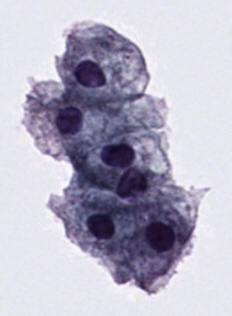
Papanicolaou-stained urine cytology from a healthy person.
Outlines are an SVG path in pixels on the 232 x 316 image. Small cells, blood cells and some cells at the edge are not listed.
- d="M66 30V48L64 54L57 59L56 68L64 82V90L74 104L81 108H118L143 95L150 84V73L139 47L109 26L92 20L80 21Z": superficial squamous epithelial cell
- d="M23 111L26 128L36 148L42 155L53 160L78 159L86 155L115 154L131 150L160 127L162 129L167 124L170 114L166 99L147 94L118 108H81L67 96L64 82L60 79L35 84Z": superficial squamous epithelial cell
- d="M180 178H172L171 144L168 137L158 129L131 150L73 159L77 169L89 181L113 195L147 196L167 188Z": superficial squamous epithelial cell
- d="M203 186L175 182L147 196H132V229L117 254V261L128 278L139 288L152 293L160 292L188 259L200 234L209 192Z": superficial squamous epithelial cell
In this view: 4 superficial squamous cells.